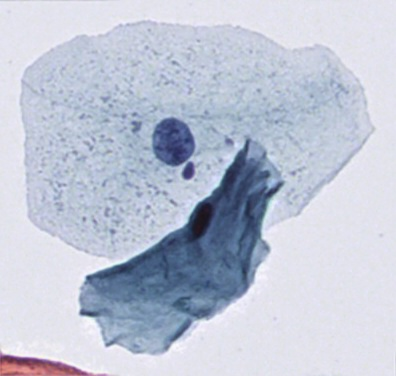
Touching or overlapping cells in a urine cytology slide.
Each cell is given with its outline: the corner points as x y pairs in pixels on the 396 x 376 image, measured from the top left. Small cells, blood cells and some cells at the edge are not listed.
Superficial squamous epithelial cell at [26 209 33 224 44 232 57 236 77 250 109 260 124 260 136 256 147 248 158 247 173 236 179 236 184 246 198 244 214 233 220 234 229 243 253 243 258 238 262 222 267 216 275 222 296 216 361 149 374 129 368 115 366 96 360 82 328 47 317 44 288 50 256 32 238 26 182 26 140 20 134 24 116 26 99 36 76 36 38 58 22 77 20 109 26 134]
Superficial squamous epithelial cell at [262 146 249 142 243 147 220 188 194 209 184 229 174 231 152 250 118 266 90 274 80 291 78 309 82 315 94 318 98 322 106 345 121 346 137 354 164 354 176 340 184 338 198 321 214 318 250 288 256 268 270 254 270 246 261 238 270 202 280 188 280 177]
2 superficial squamous cells.